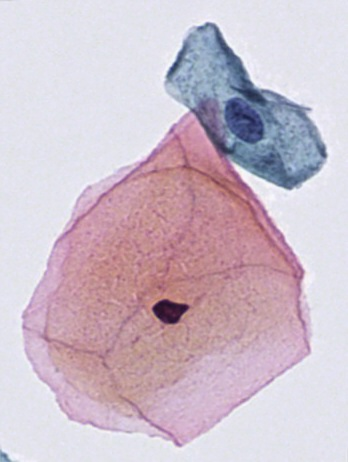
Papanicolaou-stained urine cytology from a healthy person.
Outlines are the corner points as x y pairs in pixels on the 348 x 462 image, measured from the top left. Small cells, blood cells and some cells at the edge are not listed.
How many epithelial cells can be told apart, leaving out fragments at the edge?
Cells identified: 2 superficial squamous cells.
- [188 31 180 53 166 73 164 87 200 121 216 151 251 174 287 189 294 189 315 176 328 158 328 151 307 109 255 86 237 54 228 47 220 29 214 24 200 23]: superficial squamous cell
- [213 97 200 100 169 125 147 157 87 186 78 195 71 207 66 227 46 258 41 282 24 309 21 318 23 358 53 394 64 415 75 425 121 435 154 436 168 441 174 447 181 447 224 423 252 397 275 384 289 368 309 355 311 318 304 297 306 272 298 262 295 251 272 221 266 206 242 180 230 160 225 147 227 121]: superficial squamous cell